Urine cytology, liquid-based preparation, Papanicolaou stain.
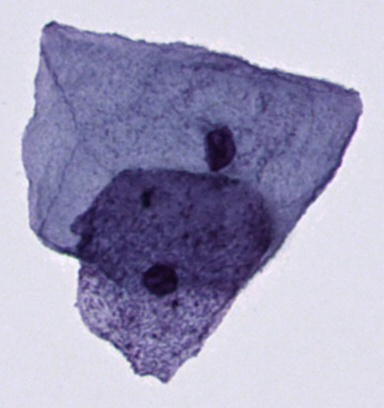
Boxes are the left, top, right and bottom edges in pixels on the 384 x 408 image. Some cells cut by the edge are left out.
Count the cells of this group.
In this view: 2 superficial squamous cells.
Superficial squamous cells: left=22, top=22, right=362, bottom=293; left=76, top=170, right=268, bottom=382